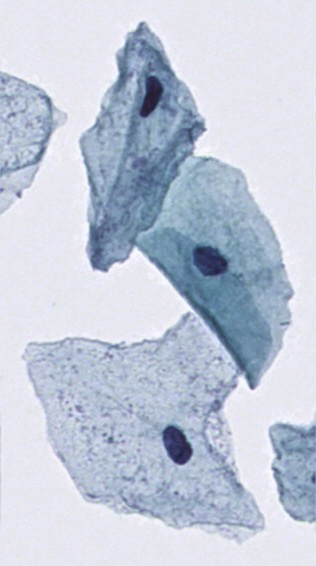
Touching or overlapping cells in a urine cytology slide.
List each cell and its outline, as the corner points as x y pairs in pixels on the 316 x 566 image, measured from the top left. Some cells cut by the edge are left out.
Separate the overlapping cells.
In this view: 3 superficial squamous cells.
Superficial squamous cell at [146 23 140 23 131 30 124 41 124 47 116 53 118 78 103 98 95 123 80 139 80 150 86 163 90 188 90 236 86 253 96 271 108 271 113 264 124 261 137 236 153 225 164 207 178 169 192 155 197 139 206 129 206 123 198 114 190 91 175 77 160 39]
Superficial squamous cell at [166 153 151 160 123 181 116 193 116 209 130 228 136 247 161 270 174 289 205 320 228 349 249 388 256 389 282 345 282 338 292 320 288 303 294 293 284 269 278 239 268 219 254 203 243 172 214 157]
Superficial squamous cell at [24 349 30 383 46 412 48 441 84 499 90 503 105 505 116 513 137 513 152 517 174 529 199 527 236 543 244 543 263 530 264 517 254 497 240 482 234 458 234 437 224 413 224 401 240 383 242 369 205 320 197 315 188 315 160 338 137 343 105 343 96 339 66 337 51 343 32 343]